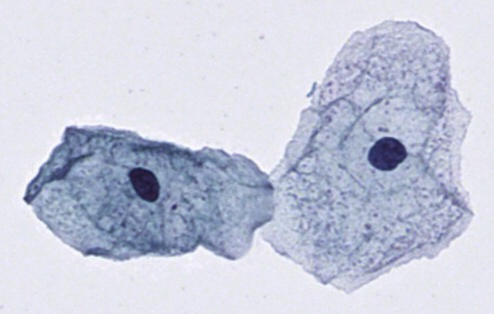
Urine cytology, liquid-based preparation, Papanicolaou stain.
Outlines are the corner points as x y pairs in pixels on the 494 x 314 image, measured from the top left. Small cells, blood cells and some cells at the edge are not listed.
Superficial squamous epithelial cell at [411 21 384 21 350 37 327 69 323 81 313 89 311 104 301 112 297 130 285 147 281 163 274 168 267 180 269 209 261 223 263 239 277 253 301 265 317 280 348 293 394 267 415 259 429 259 439 255 473 220 469 197 461 183 461 146 469 129 471 115 459 103 459 97 451 83 451 54 448 45 433 32]
Superficial squamous epithelial cell at [25 191 25 200 34 207 35 215 63 242 84 255 113 261 126 261 144 255 176 257 197 247 204 247 225 259 237 259 251 249 253 235 273 212 271 182 249 158 229 155 213 147 191 151 174 143 150 141 131 131 103 125 66 128 60 143]
In this view: 2 superficial squamous cells.